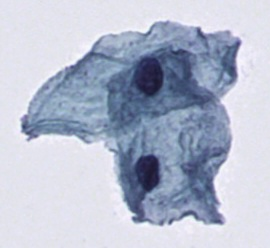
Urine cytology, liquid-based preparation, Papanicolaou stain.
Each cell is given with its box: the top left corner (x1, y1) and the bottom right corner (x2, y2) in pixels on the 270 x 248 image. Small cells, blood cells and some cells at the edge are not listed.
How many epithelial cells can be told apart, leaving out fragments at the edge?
Cells identified: 2 superficial squamous cells.
Superficial squamous cells: x1=21, y1=20, x2=241, y2=144; x1=105, y1=50, x2=233, y2=226